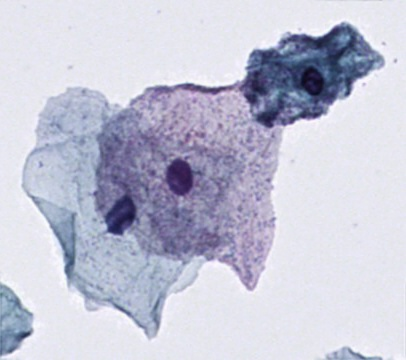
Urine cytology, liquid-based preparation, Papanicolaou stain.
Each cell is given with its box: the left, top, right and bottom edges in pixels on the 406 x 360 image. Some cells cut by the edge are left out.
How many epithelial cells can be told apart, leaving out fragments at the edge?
Cells identified: 3 superficial squamous cells.
- left=241, top=22, right=384, bottom=126: superficial squamous epithelial cell
- left=93, top=80, right=287, bottom=290: superficial squamous epithelial cell
- left=21, top=86, right=223, bottom=338: superficial squamous epithelial cell